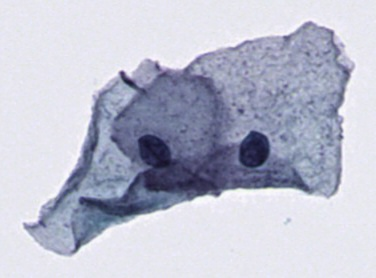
Urine cytology, liquid-based preparation, Papanicolaou stain.
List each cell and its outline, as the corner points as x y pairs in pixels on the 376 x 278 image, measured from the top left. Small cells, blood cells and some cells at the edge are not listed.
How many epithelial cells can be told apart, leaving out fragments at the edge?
In this view: 2 superficial squamous cells.
- [354 61 344 52 344 45 336 33 318 23 304 23 300 29 288 35 249 39 233 47 204 53 189 62 188 67 182 71 161 72 139 90 114 123 112 133 118 145 150 169 176 177 192 177 212 195 227 189 294 189 316 197 332 197 342 181 342 118 338 110 344 102 346 87 354 71]: superficial squamous cell
- [208 79 186 71 162 69 155 63 144 63 134 73 120 72 94 96 88 134 75 169 58 195 43 205 38 219 24 225 26 233 48 251 71 256 118 223 142 214 162 211 200 195 216 195 222 192 222 162 228 145 228 113 219 92]: superficial squamous cell